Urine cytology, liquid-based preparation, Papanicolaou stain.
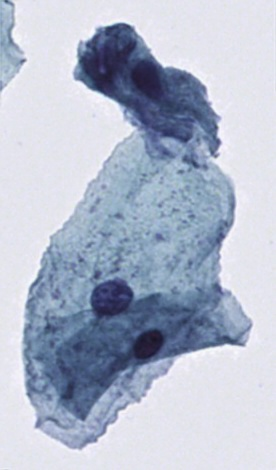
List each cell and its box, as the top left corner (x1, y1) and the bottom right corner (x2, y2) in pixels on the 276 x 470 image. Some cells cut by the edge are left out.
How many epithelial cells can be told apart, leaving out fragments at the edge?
In this view: 3 superficial squamous cells.
Superficial squamous cells: x1=74, y1=23, x2=220, y2=161; x1=22, y1=129, x2=250, y2=449; x1=48, y1=283, x2=252, y2=441